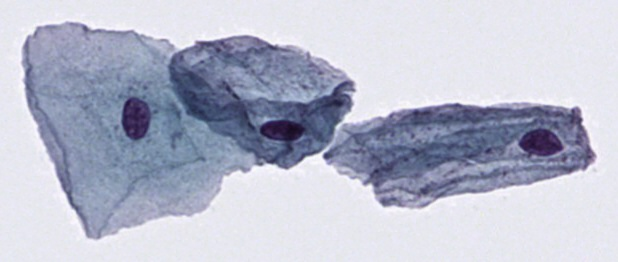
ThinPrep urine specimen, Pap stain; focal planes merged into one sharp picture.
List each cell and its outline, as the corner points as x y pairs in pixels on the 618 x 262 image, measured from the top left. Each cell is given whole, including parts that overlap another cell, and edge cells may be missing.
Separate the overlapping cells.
In this view: 3 superficial squamous cells.
1. Superficial squamous cell: [169 57 167 74 171 87 189 115 203 121 215 133 233 140 247 151 255 163 291 169 305 157 324 150 331 143 338 124 353 105 355 85 349 77 297 45 275 45 252 35 236 35 218 41 202 41 183 51 176 51]
2. Superficial squamous cell: [26 40 21 62 27 106 55 163 61 187 89 239 102 239 121 229 135 227 166 215 193 215 212 202 221 189 226 174 249 170 262 162 261 135 241 100 225 86 189 63 171 41 154 39 135 31 91 29 83 23 45 25]
3. Superficial squamous cell: [597 158 578 109 529 103 507 103 490 107 437 105 401 109 386 117 345 123 337 129 323 155 325 162 338 174 369 185 377 201 383 206 422 209 437 199 453 195 486 193 577 173 593 165]